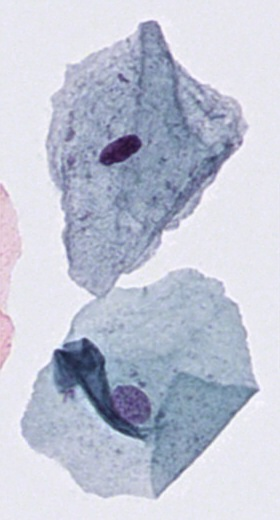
Touching or overlapping cells in a urine cytology slide.
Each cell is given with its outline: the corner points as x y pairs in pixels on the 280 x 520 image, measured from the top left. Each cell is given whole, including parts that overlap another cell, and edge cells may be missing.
- [154 20 142 23 135 33 120 43 95 52 78 64 70 65 66 70 64 87 52 98 54 113 46 138 48 172 62 192 62 210 66 218 62 241 68 258 68 274 78 285 96 296 110 292 122 274 147 261 157 250 162 233 166 230 174 230 194 212 204 190 214 182 222 164 242 144 246 130 240 104 196 82 173 59 160 24]: superficial squamous epithelial cell
- [220 280 204 276 192 268 181 268 148 287 116 288 85 305 74 316 65 343 34 380 30 402 20 424 26 442 37 452 58 460 84 491 106 497 130 494 158 498 216 440 240 408 258 392 248 353 248 336 240 310 225 294]: superficial squamous epithelial cell
2 superficial squamous cells.